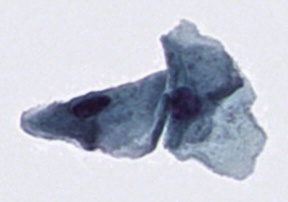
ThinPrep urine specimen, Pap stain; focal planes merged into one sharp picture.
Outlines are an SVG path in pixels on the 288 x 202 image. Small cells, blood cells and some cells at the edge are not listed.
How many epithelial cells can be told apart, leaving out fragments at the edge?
In this view: 2 superficial squamous cells.
- d="M181 21L160 39L168 61L170 80L164 98V110L168 119L164 131L166 149L176 159H194L204 163L215 173L243 181L252 175L256 159L266 145V133L252 114L256 91L219 40L203 36L192 21Z": superficial squamous epithelial cell
- d="M172 79L167 73H155L114 89L94 91L70 101L28 109L20 116V127L34 137L67 141L86 151H102L118 159H140L155 150L160 143L162 129L168 117V90Z": superficial squamous epithelial cell